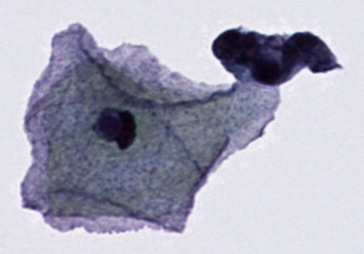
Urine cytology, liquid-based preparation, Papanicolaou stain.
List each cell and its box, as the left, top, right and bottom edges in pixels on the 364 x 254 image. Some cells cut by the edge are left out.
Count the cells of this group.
Cells identified: 2 superficial squamous cells.
Superficial squamous epithelial cell at left=210, top=27, right=338, bottom=87
Superficial squamous epithelial cell at left=20, top=23, right=280, bottom=233